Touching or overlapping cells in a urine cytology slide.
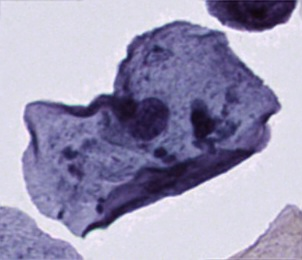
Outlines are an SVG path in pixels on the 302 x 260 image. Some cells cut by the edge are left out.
- d="M189 21L152 26L130 40L126 55L118 64L111 82L112 107L119 121L108 120L100 128L116 147L151 166L150 182L155 189L172 195L200 190L256 156L268 139L281 108L265 83L238 62L230 41L224 35Z": superficial squamous epithelial cell
- d="M184 119L158 102H149L120 92L98 95L89 104L78 108L48 100L28 102L23 108V119L29 133V142L21 155L20 169L30 200L44 217L76 240L105 231L156 205L186 185L201 166L202 154L197 135Z": superficial squamous epithelial cell
In this view: 2 superficial squamous cells.